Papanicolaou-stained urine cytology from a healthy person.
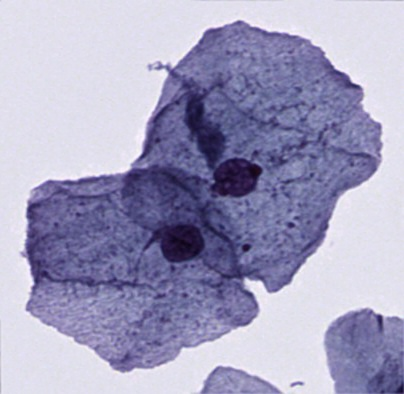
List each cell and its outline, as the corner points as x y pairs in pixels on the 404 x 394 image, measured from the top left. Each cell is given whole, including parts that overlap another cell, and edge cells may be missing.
1. Superficial squamous cell: [234 21 229 25 204 31 196 47 165 79 158 106 146 123 140 157 133 169 124 176 122 201 126 211 133 218 160 233 164 249 174 258 200 257 218 272 262 281 270 292 276 293 289 284 301 264 324 241 339 196 369 178 382 163 382 130 362 107 363 89 332 66 320 47 296 35 270 33 246 22]
2. Superficial squamous cell: [175 167 135 167 120 175 48 181 32 189 28 195 28 236 24 256 28 259 34 277 34 286 26 305 28 313 80 345 90 347 117 371 160 366 178 357 184 347 195 347 214 341 230 330 248 325 260 313 258 300 248 289 244 279 240 254 226 217 200 179]
Cells identified: 2 superficial squamous cells.